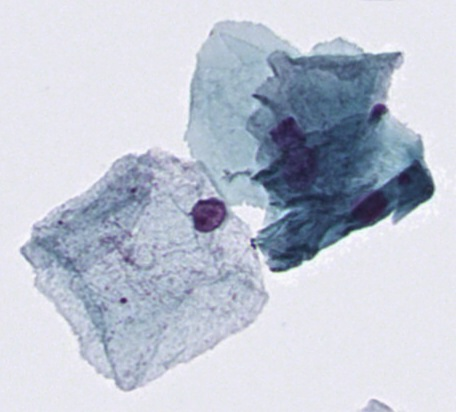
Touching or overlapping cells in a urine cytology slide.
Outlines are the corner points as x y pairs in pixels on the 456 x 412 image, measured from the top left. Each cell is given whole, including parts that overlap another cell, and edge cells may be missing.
1. Superficial squamous cell: [219 22 212 28 196 58 196 70 190 86 188 126 184 135 184 142 192 158 204 166 214 189 234 206 252 204 279 212 304 206 341 206 349 202 364 187 376 154 376 127 388 116 386 96 394 70 404 61 403 56 398 52 368 54 343 38 324 42 315 47 310 55 302 56 269 28 256 22]
2. Superficial squamous cell: [386 104 376 104 369 111 344 119 327 130 306 134 278 152 266 175 282 176 295 181 300 186 302 196 289 213 271 222 258 233 256 245 263 254 268 269 273 272 286 272 298 267 352 231 368 228 387 218 399 222 431 198 434 193 434 181 424 162 422 138 400 120 392 118]
3. Superficial squamous cell: [157 148 142 154 128 154 116 160 91 189 56 206 50 214 32 226 30 240 20 249 34 266 36 290 52 302 68 322 77 338 82 358 125 392 150 383 172 367 194 360 232 334 248 328 268 300 262 264 248 224 233 212 231 202 226 197 227 180 215 176 198 160 186 160]
3 superficial squamous cells.